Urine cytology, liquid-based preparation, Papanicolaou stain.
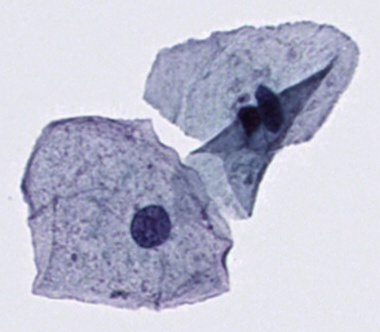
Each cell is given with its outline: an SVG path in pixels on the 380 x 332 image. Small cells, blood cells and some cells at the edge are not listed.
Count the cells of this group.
3 superficial squamous cells.
1. Superficial squamous epithelial cell: d="M360 50L353 39L340 29L306 20L261 28L244 26L216 32L208 38L188 40L162 49L156 56L144 84V100L156 112L176 124L183 133L204 140L205 146L226 158L244 150H261L271 156L287 144L304 143L314 136L330 116L334 104L354 76Z"
2. Superficial squamous epithelial cell: d="M336 59L324 69L286 90L275 91L269 87L257 86L236 116L182 162L180 184L176 191L178 213L200 218L253 217L255 196L260 181L297 120L302 104L320 85Z"
3. Superficial squamous epithelial cell: d="M40 132L22 178V194L28 206V228L32 234L36 276L32 282L34 294L45 298L76 300L128 310H168L208 300L229 290L230 276L226 267V256L234 244L230 226L212 206L199 174L186 166L176 151L158 140L148 119L120 120L103 116H74L52 121Z"